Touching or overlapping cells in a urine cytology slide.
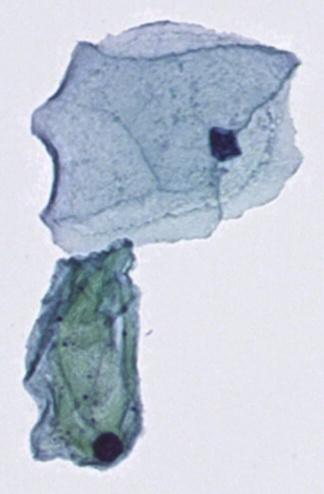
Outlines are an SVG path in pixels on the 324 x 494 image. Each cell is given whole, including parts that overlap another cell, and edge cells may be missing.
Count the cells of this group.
Cells identified: 2 superficial squamous cells.
1. Superficial squamous epithelial cell: d="M300 57L234 33H215L202 25L176 21H154L128 29L120 35L108 36L98 43L83 41L78 44L58 91L33 112L30 121L32 132L44 143L54 163L50 201L40 217L42 223L51 231L55 245L67 253L88 255L120 243L141 245L206 237L214 231L222 218L236 219L246 210L272 201L282 191L287 178L302 163V155L294 141V123L288 101L290 81L297 71Z"
2. Superficial squamous epithelial cell: d="M127 239L116 240L106 248L88 255L64 257L55 265L50 288L42 299L39 319L26 343L22 385L33 396L40 411V418L30 433V453L36 461L66 459L79 467L106 471L130 455L144 430V408L138 371V308L142 293L130 275L136 264L133 245Z"